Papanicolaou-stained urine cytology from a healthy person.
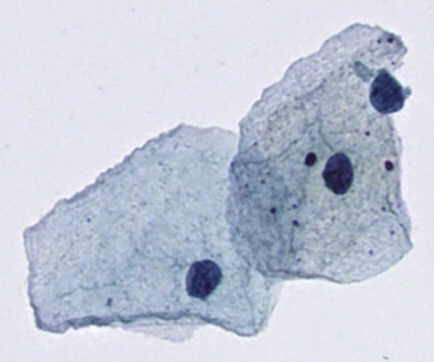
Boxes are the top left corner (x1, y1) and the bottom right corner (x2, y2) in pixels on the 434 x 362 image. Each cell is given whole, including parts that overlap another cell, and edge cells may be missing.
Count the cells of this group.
In this view: 2 superficial squamous cells.
Superficial squamous epithelial cell at x1=225, y1=23, x2=411, y2=283
Superficial squamous epithelial cell at x1=23, y1=124, x2=301, y2=343